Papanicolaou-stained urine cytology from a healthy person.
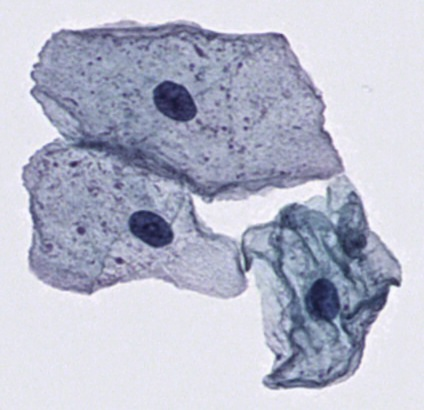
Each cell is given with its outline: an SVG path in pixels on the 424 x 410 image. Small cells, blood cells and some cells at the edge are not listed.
Superficial squamous epithelial cell at d="M32 71L33 100L41 105L54 127L67 140L88 150L112 155L150 175L172 179L208 203L239 201L271 189H288L312 181H325L344 171L342 157L324 127V99L290 49L289 41L281 33H214L191 21L141 25L124 20L90 29H64L56 31L47 40Z"
Superficial squamous epithelial cell at d="M24 165L22 181L30 195L28 205L32 217V245L28 263L31 272L46 284L56 289L90 295L99 289L126 281L161 279L180 289L220 299H233L247 289L248 257L240 241L234 237L220 235L209 228L198 217L192 193L184 178L174 167L148 150L124 145L107 137L78 141L57 139L36 152Z"
Superficial squamous epithelial cell at d="M344 177L334 179L323 194L312 197L308 203H288L270 222L250 225L240 240L242 264L252 273L262 303V330L266 345L274 356V367L263 379L268 389H322L342 383L354 375L360 367L370 327L383 309L390 288L402 283L400 264L368 227L360 195L354 185Z"
Cells identified: 3 superficial squamous cells.